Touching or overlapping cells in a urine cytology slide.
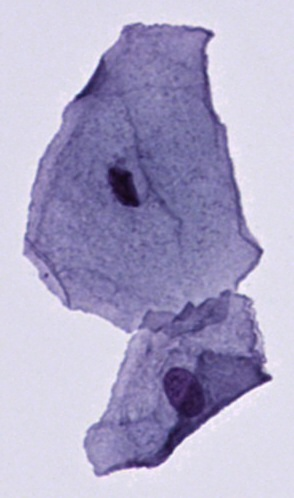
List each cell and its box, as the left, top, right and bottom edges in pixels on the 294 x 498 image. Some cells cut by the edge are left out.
Superficial squamous cell at left=23, top=23, right=263, bottom=335
Superficial squamous cell at left=83, top=293, right=271, bottom=477
2 superficial squamous cells.